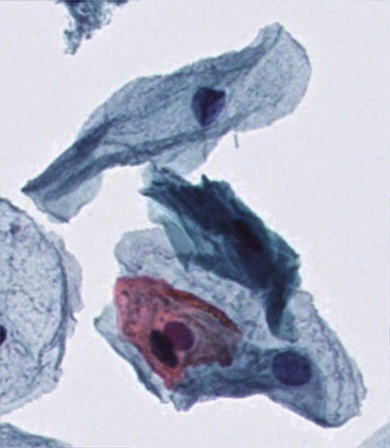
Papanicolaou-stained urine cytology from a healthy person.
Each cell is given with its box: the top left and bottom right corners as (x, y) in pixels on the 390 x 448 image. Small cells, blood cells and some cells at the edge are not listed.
Superficial squamous cells: (25, 24), (311, 222); (141, 173), (301, 306); (114, 225), (273, 341); (109, 272), (247, 389); (238, 281), (372, 430); (171, 342), (331, 427)
In this view: 6 superficial squamous cells.